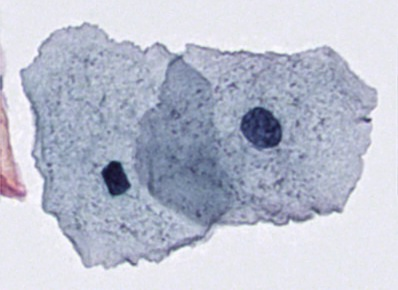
Papanicolaou-stained urine cytology from a healthy person.
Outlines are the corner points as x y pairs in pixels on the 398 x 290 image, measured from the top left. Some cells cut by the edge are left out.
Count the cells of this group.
In this view: 2 superficial squamous cells.
1. Superficial squamous cell: [186 45 183 53 169 63 157 102 144 113 137 131 133 163 154 200 191 222 222 227 255 223 286 225 291 221 305 223 317 215 343 211 363 172 363 155 371 144 371 113 377 105 375 91 363 83 340 58 339 53 330 47 322 46 300 53 249 53]
2. Superficial squamous cell: [55 31 44 40 34 62 21 71 23 90 31 104 35 126 33 161 45 182 41 198 44 211 55 216 60 229 87 267 113 269 122 263 159 263 175 249 195 247 208 241 214 229 222 224 229 213 233 196 219 157 211 88 206 79 183 57 172 54 162 43 143 49 131 41 115 41 103 29 89 23]